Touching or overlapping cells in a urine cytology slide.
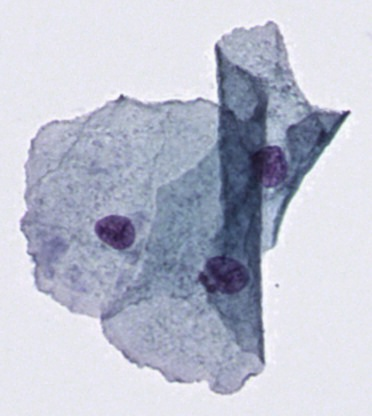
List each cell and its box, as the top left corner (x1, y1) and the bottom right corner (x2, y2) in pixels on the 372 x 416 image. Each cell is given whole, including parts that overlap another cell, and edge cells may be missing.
1. Superficial squamous cell: x1=214, y1=22, x2=349, y2=252
2. Superficial squamous cell: x1=21, y1=94, x2=268, y2=318
3. Superficial squamous cell: x1=100, y1=122, x2=266, y2=396
3 superficial squamous cells.